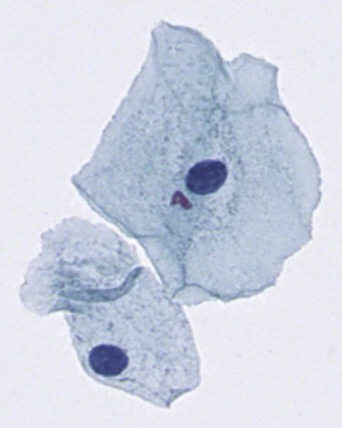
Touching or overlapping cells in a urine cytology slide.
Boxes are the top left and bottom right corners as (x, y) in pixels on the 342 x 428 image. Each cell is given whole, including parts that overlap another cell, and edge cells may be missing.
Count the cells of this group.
Cells identified: 3 superficial squamous cells.
1. Superficial squamous epithelial cell: (73, 22), (321, 306)
2. Superficial squamous epithelial cell: (19, 218), (139, 314)
3. Superficial squamous epithelial cell: (62, 266), (201, 408)